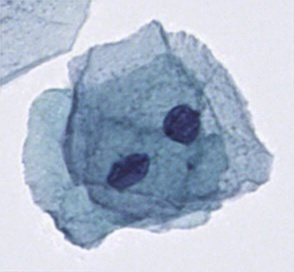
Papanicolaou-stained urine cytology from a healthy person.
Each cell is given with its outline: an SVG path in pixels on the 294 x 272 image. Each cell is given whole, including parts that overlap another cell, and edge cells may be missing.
- d="M153 20L124 40L93 47L70 62L69 77L72 89L61 138V158L69 180L83 190L87 198L112 221L113 226L167 230L208 215L226 200L243 196L265 183L271 174L272 158L269 150L253 131L244 96L209 48L187 32L164 31L161 22Z": superficial squamous epithelial cell
- d="M171 53H163L123 76L77 90H46L31 103L25 118L26 132L21 160L23 178L60 236L79 251L89 253L114 234L125 230L142 231L155 228L161 232L199 228L206 225L210 217L223 208L225 199L218 183L231 168L234 153L228 140L223 136L213 135L206 129L202 119L207 98L204 84Z": superficial squamous epithelial cell
Cells identified: 2 superficial squamous cells.